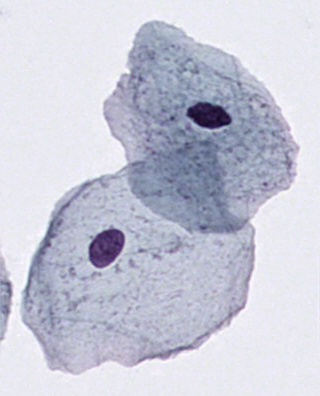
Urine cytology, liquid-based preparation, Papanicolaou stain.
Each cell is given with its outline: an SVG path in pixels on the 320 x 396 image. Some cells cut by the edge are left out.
1. Superficial squamous epithelial cell: d="M150 20L135 36L126 60L128 70L102 107L111 133L126 149L127 180L138 198L158 216L193 232H231L249 222L268 199L291 186L296 178L298 144L269 91L233 56L218 48L194 42L175 26L159 20Z"
2. Superficial squamous epithelial cell: d="M208 144L190 142L163 154L131 162L117 174L83 182L58 200L52 210L48 232L30 264L26 290L20 303L21 320L42 346L46 364L51 370L82 374L108 360H114L122 366H134L146 360H168L183 352L200 348L212 335L225 329L248 301L250 276L256 260V232L247 219L230 208L222 170Z"
2 superficial squamous cells.